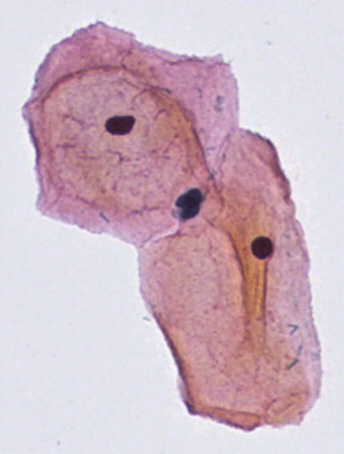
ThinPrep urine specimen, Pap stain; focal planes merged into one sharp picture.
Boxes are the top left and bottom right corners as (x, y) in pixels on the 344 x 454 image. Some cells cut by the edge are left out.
1. Superficial squamous cell: (22, 23), (240, 247)
2. Superficial squamous cell: (139, 126), (324, 431)
2 superficial squamous cells.